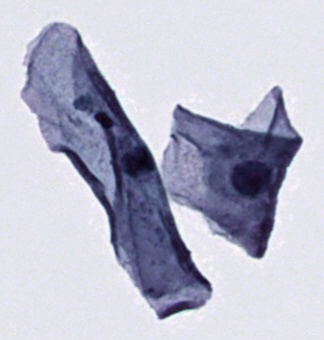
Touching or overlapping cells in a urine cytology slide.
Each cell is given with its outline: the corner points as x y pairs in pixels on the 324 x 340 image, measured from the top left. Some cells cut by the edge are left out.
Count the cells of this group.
2 superficial squamous cells.
- [176 106 172 112 172 134 160 161 160 173 169 198 175 204 200 212 216 236 232 242 258 260 264 258 274 228 278 192 284 183 289 164 302 146 301 136 290 123 281 87 272 88 260 106 240 126 204 118 182 106]: superficial squamous epithelial cell
- [50 24 27 48 24 59 26 82 20 94 25 104 36 114 44 142 52 152 67 155 110 216 110 237 118 261 157 314 165 318 175 310 201 307 212 290 208 280 192 262 190 252 178 235 156 160 123 112 117 96 97 68 77 30 64 22]: superficial squamous epithelial cell